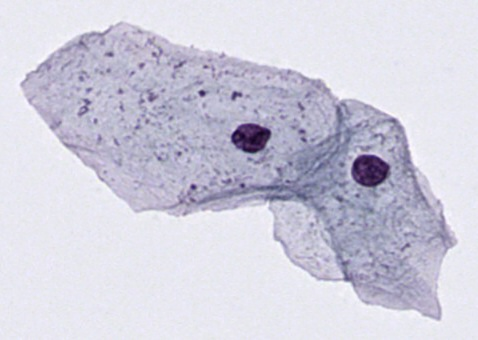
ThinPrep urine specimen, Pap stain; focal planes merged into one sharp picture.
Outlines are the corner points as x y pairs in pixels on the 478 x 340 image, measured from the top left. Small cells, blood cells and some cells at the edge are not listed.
1. Superficial squamous cell: [21 82 21 90 27 102 47 122 56 137 137 212 161 210 174 216 188 216 193 212 220 212 277 201 314 202 328 185 347 170 353 156 353 143 343 105 323 81 303 76 294 70 254 64 221 52 177 46 159 34 126 22 120 22 101 32 85 32 68 41 43 64 29 72]
2. Superficial squamous cell: [342 101 335 109 335 128 318 144 296 152 277 179 272 212 276 241 282 244 293 264 315 279 325 282 349 279 359 292 362 302 371 308 408 310 431 320 440 320 439 265 444 253 457 244 457 237 445 219 441 201 409 155 407 132 403 124 364 102]
2 superficial squamous cells.